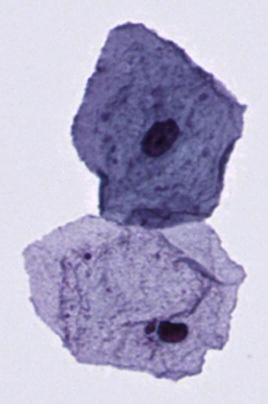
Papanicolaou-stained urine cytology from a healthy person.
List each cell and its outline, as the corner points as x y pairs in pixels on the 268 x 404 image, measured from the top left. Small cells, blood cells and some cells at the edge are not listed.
1. Superficial squamous cell: [120 24 111 30 98 56 96 70 86 84 84 99 73 120 70 133 72 143 83 163 102 182 98 193 98 210 109 222 147 230 165 230 178 224 206 219 220 200 225 168 234 144 243 130 246 110 225 85 194 63 180 46 163 39 138 22]
2. Superficial squamous cell: [25 249 22 256 24 268 30 276 32 306 40 318 59 335 71 355 83 364 114 366 122 370 147 372 163 380 181 380 186 376 200 374 206 352 224 348 228 342 232 314 238 302 238 286 246 280 245 269 226 254 211 225 191 217 184 210 163 206 137 206 115 220 88 214 52 230]
In this view: 2 superficial squamous cells.